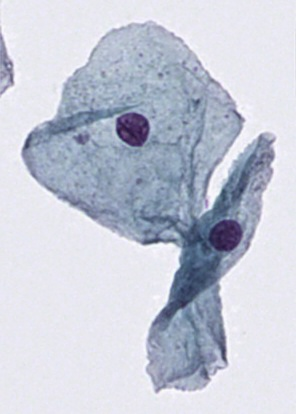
Touching or overlapping cells in a urine cytology slide.
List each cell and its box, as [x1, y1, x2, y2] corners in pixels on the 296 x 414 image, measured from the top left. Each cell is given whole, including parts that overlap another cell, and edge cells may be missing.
1. Superficial squamous cell: [22, 21, 244, 247]
2. Superficial squamous cell: [168, 131, 276, 305]
3. Superficial squamous cell: [146, 210, 230, 394]
In this view: 3 superficial squamous cells.